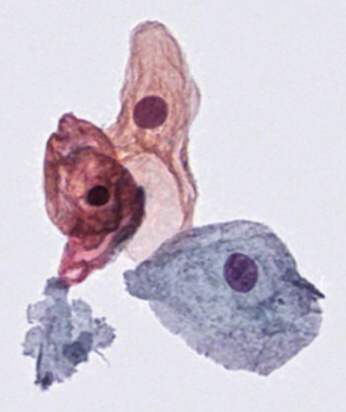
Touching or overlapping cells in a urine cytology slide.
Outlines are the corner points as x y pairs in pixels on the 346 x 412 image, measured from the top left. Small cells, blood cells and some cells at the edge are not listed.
Superficial squamous epithelial cell at [143 20 129 36 129 57 119 92 119 112 107 129 107 140 113 151 115 193 124 212 129 239 136 236 137 244 143 252 154 248 155 252 151 256 153 258 159 253 164 253 169 258 182 248 191 234 193 215 199 198 198 185 189 168 187 143 189 130 201 108 201 92 193 80 181 46 168 27 156 20]
Superficial squamous epithelial cell at [63 113 44 152 42 194 46 214 62 233 73 238 85 239 109 234 118 230 135 213 141 201 141 187 106 134 83 118 70 112]
Superficial squamous epithelial cell at [145 187 122 188 73 219 69 235 60 247 56 265 57 276 66 290 74 281 83 279 91 269 97 269 117 254 138 231 146 208]
Superficial squamous epithelial cell at [126 272 125 286 137 298 149 301 162 325 182 337 195 351 223 368 251 370 267 376 311 344 321 330 322 292 299 274 289 248 273 230 260 222 231 220 200 228 183 228 161 245 155 254]
In this view: 4 superficial squamous cells.